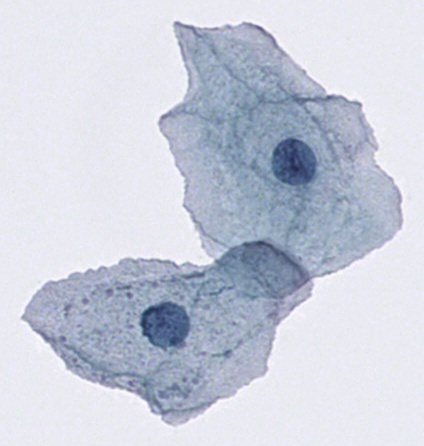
Papanicolaou-stained urine cytology from a healthy person.
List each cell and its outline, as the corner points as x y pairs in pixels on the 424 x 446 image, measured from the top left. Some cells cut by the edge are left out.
Superficial squamous cell at [174 23 174 32 180 43 188 73 188 91 182 103 160 117 158 127 170 143 176 167 184 179 182 203 194 221 206 255 214 260 217 274 223 281 249 294 281 297 314 277 333 273 383 246 400 231 404 220 402 196 393 181 374 161 378 143 358 102 339 95 326 95 321 86 285 54 266 29 253 23 222 27 194 27 178 21]
Superficial squamous cell at [312 277 295 257 268 241 251 241 236 245 207 267 198 267 191 263 179 265 167 259 124 259 114 267 98 267 73 273 62 281 46 284 29 303 24 312 24 321 44 337 74 374 105 387 133 392 143 398 151 411 167 424 184 425 205 412 212 403 232 397 242 386 268 373 268 361 277 326 290 311 311 295]
2 superficial squamous cells.